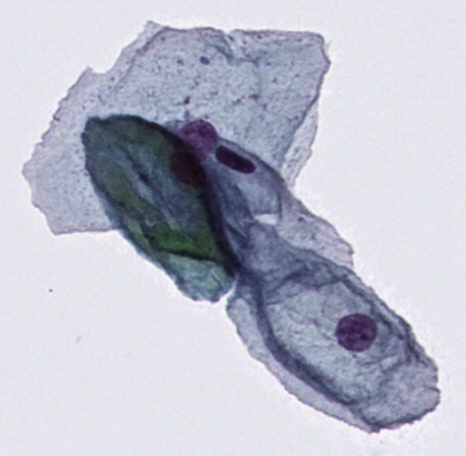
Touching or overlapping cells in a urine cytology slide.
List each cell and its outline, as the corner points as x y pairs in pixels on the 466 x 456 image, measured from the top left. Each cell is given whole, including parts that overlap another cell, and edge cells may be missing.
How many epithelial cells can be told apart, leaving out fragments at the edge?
3 superficial squamous cells.
- [22 164 21 171 27 186 57 238 77 239 108 228 137 229 150 234 173 235 184 243 197 263 213 279 220 293 227 299 239 303 257 305 275 297 325 284 343 276 356 257 348 242 296 201 294 170 304 160 314 141 318 97 333 63 331 50 323 37 308 28 200 39 198 33 159 27 146 21 132 47 123 52 108 70 98 72 87 64 83 71 74 76 74 81 53 107]: superficial squamous epithelial cell
- [90 116 79 126 77 140 82 148 87 175 109 228 121 232 143 258 169 274 184 295 200 302 219 301 243 268 247 241 257 222 258 213 273 208 283 194 279 179 271 169 250 157 246 172 243 175 239 174 220 156 219 150 223 142 209 126 195 124 184 129 169 128 128 112 98 112]: superficial squamous epithelial cell
- [240 270 235 288 225 303 227 315 235 324 250 355 259 360 285 390 317 412 366 432 399 429 421 419 441 404 441 392 437 384 439 368 427 356 407 320 381 302 376 293 364 285 347 265 312 250 304 250 277 240 273 256 266 265]: superficial squamous epithelial cell